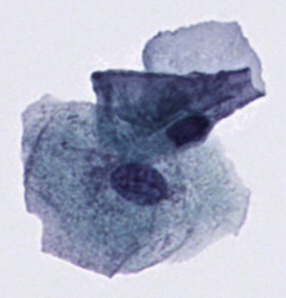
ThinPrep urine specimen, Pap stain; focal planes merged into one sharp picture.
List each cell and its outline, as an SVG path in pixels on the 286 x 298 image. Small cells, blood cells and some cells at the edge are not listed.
- d="M240 25L235 21H203L181 29L163 31L152 38L143 50L144 73L124 69L95 71L91 76V87L97 99V131L103 145L132 161L157 163L203 143L219 119L226 118L253 99L263 97L265 84L261 79V63L247 43Z": superficial squamous epithelial cell
- d="M26 109L23 115L21 143L25 169V207L43 223L41 248L47 255L65 259L106 277H114L119 273L143 271L163 261H185L215 240L236 234L244 224L249 211L250 191L241 183L223 145L215 139H209L211 125L197 115H185L173 121H157L127 115L100 103L61 101L53 95L41 98Z": superficial squamous epithelial cell
2 superficial squamous cells.